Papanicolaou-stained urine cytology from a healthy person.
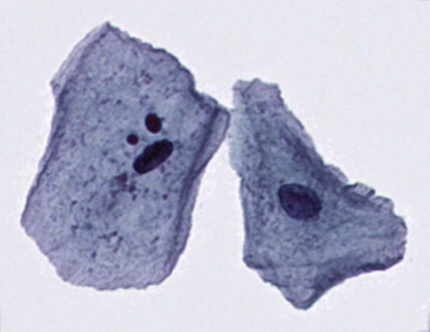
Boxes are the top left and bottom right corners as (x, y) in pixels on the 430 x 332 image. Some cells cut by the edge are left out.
- (21, 22), (231, 290): superficial squamous epithelial cell
- (227, 80), (407, 310): superficial squamous epithelial cell
2 superficial squamous cells.